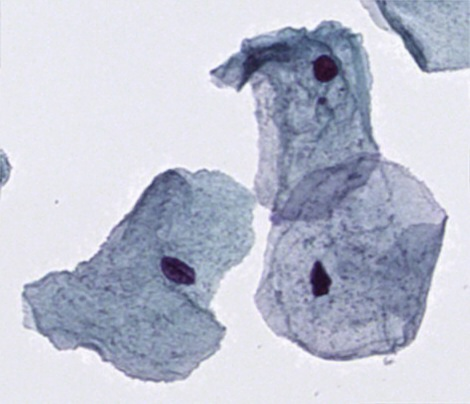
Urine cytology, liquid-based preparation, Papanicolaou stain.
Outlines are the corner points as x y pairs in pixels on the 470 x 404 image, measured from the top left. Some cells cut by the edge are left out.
Superficial squamous epithelial cell at [333 20 325 20 313 32 281 34 276 47 259 62 249 81 255 96 259 126 259 166 253 190 257 199 269 208 274 219 281 222 322 221 344 205 363 186 381 161 381 152 371 128 373 74 363 38]
Superficial squamous epithelial cell at [377 154 357 156 309 172 271 209 271 230 267 235 263 273 253 302 275 334 291 340 317 358 358 360 369 356 390 356 412 343 424 318 433 270 447 224 447 213 433 198 431 190 407 168 384 160]
Superficial squamous epithelial cell at [255 196 232 177 216 170 187 172 183 168 171 168 162 172 145 189 133 210 110 232 96 255 73 270 53 272 26 285 21 292 24 325 45 336 59 350 91 350 101 360 115 366 130 378 146 382 185 380 202 361 219 350 225 336 223 323 209 306 224 276 244 259 255 242]
3 superficial squamous cells.